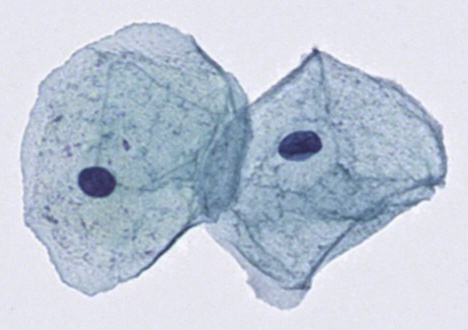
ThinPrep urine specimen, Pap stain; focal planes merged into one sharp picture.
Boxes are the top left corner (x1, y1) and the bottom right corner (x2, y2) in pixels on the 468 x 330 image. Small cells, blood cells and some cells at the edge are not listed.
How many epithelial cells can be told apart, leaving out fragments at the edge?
Cells identified: 2 superficial squamous cells.
- x1=20, y1=23, x2=252, y2=295: superficial squamous epithelial cell
- x1=192, y1=51, x2=448, y2=311: superficial squamous epithelial cell